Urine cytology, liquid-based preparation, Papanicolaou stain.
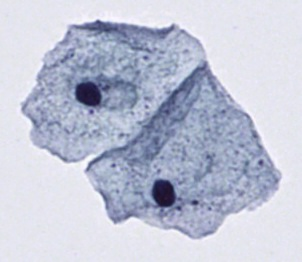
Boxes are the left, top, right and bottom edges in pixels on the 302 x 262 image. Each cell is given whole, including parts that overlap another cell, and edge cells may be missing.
Superficial squamous cells: left=21, top=21, right=208, bottom=163; left=85, top=67, right=281, bottom=239
Cells identified: 2 superficial squamous cells.